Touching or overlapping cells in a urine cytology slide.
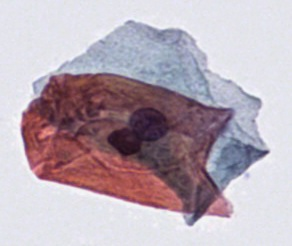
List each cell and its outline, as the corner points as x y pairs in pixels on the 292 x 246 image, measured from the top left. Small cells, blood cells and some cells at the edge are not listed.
- [33 81 38 108 53 125 104 153 141 164 153 171 178 195 183 217 190 226 195 225 209 211 234 179 270 154 270 148 261 139 255 124 260 100 248 96 227 79 207 68 206 55 195 40 178 29 156 30 141 22 127 22 52 74]: superficial squamous epithelial cell
- [23 111 21 136 24 155 32 173 45 182 63 184 80 191 157 208 174 215 226 219 233 216 231 200 222 193 206 168 207 159 229 126 233 112 210 108 199 100 173 95 159 86 144 85 100 73 51 77 39 99 34 99]: superficial squamous epithelial cell
Cells identified: 2 superficial squamous cells.